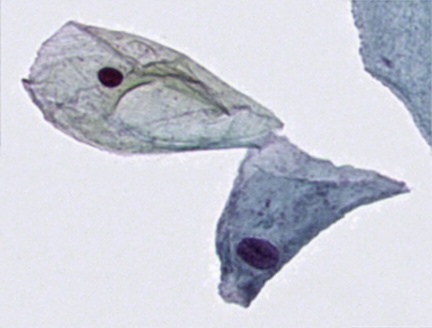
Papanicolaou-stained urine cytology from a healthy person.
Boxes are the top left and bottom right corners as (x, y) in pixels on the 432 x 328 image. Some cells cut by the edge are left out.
Superficial squamous cells: (22, 20), (282, 156); (214, 134), (408, 308)
Cells identified: 2 superficial squamous cells.